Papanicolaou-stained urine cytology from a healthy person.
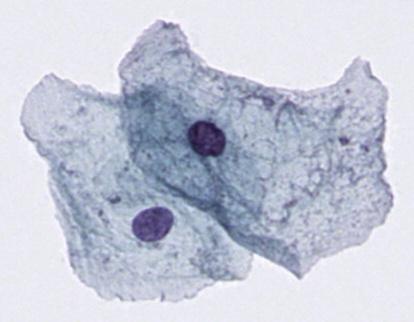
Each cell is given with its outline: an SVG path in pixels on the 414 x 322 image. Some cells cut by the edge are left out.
1. Superficial squamous cell: d="M135 41L117 69L121 79V91L117 95L119 129L131 163L153 185L211 216L241 247L275 262L296 277L307 275L323 257L365 243L370 232L386 219L393 206L391 188L385 180L387 160L383 151L388 94L367 60L362 57L355 60L333 85L310 91H289L267 87L250 79L211 69L192 52L177 23L155 22Z"
2. Superficial squamous cell: d="M31 89L21 109V125L28 140L49 165V189L57 219L64 229L69 262L85 285L109 301L175 303L193 298L213 283L243 281L249 277L255 247L261 235V208L265 187L255 153L246 143L221 123L203 115L189 99L163 85L126 89L118 95L97 91L89 85H77L57 75H47Z"
2 superficial squamous cells.